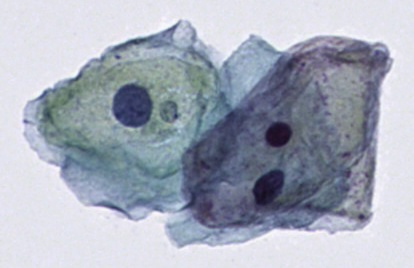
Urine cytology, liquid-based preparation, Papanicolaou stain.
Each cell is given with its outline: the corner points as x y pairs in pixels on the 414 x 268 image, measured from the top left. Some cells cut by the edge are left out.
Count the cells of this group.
In this view: 3 superficial squamous cells.
- [192 22 178 21 151 36 111 46 99 60 91 59 85 62 72 79 58 81 27 103 23 116 24 140 33 147 42 162 59 167 61 183 86 206 112 212 132 223 139 223 153 213 200 212 215 202 219 185 226 177 228 162 240 148 240 134 253 114 254 103 243 77 226 58 205 45]: superficial squamous cell
- [386 45 368 44 332 34 313 36 288 48 257 87 184 156 183 196 197 222 208 227 222 223 241 229 262 227 283 232 322 231 330 234 367 229 373 222 378 185 379 96 384 81 394 66]: superficial squamous cell
- [313 58 292 52 279 52 259 35 251 35 231 57 217 77 215 95 200 109 195 144 195 191 190 203 175 211 163 223 163 234 169 243 179 248 203 244 210 248 225 249 249 242 273 230 300 230 341 205 349 193 349 155 340 146 338 132 329 117 323 69]: superficial squamous cell